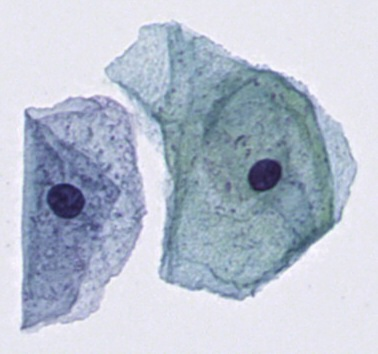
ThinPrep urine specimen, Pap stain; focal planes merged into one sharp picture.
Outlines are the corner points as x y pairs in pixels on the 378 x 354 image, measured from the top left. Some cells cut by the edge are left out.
Superficial squamous epithelial cell at [148 25 140 32 137 43 107 67 107 74 119 85 136 113 153 123 159 131 167 170 165 227 161 241 159 277 166 283 189 291 209 291 226 299 242 301 287 271 313 243 339 223 357 175 357 165 341 125 325 113 309 93 306 84 273 69 253 67 179 23]
Superficial squamous epithelial cell at [106 95 71 97 54 107 31 107 25 113 21 229 23 331 33 333 53 323 83 320 95 313 102 303 105 288 122 271 141 235 147 205 143 179 137 166 137 123 124 106]
Cells identified: 2 superficial squamous cells.